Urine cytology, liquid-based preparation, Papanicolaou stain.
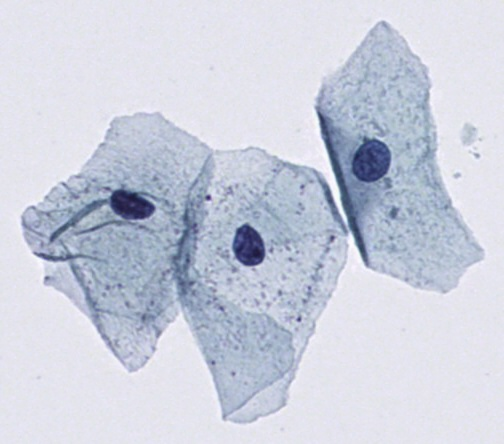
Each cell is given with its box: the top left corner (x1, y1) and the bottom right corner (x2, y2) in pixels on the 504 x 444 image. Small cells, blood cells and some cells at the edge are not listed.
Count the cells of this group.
Cells identified: 3 superficial squamous cells.
Superficial squamous cells: x1=316, y1=22, x2=484, y2=292; x1=20, y1=112, x2=214, y2=370; x1=172, y1=147, x2=348, y2=424